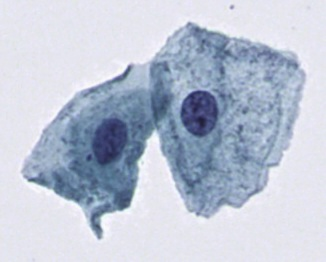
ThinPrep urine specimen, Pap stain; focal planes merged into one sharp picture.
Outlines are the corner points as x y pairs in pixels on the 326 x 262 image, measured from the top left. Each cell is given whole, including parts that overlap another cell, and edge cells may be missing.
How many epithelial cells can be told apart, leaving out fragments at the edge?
2 superficial squamous cells.
Superficial squamous epithelial cell at [189 23 167 39 150 63 149 98 161 147 169 161 171 175 185 201 185 207 199 217 211 217 221 207 242 206 264 188 268 170 281 162 283 153 291 142 306 76 294 53 278 51 269 45 248 39 233 39]
Superficial squamous epithelial cell at [151 65 131 63 110 81 79 91 43 131 21 169 21 175 33 184 49 187 66 199 79 203 90 225 100 237 99 223 102 217 111 212 123 211 133 198 139 178 139 163 169 107 169 80]